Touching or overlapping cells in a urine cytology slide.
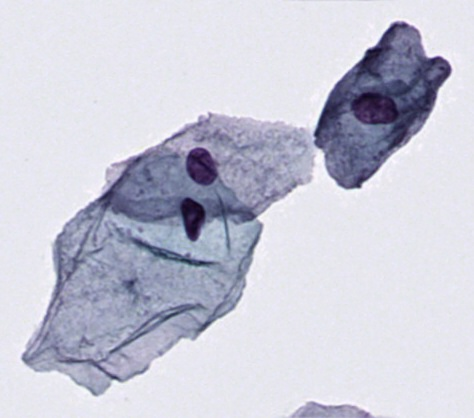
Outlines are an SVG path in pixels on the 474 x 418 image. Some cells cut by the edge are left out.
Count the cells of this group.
Cells identified: 3 superficial squamous cells.
Superficial squamous cell at d="M405 21H399L388 28L377 45L338 82L328 97L315 127L313 138L323 155V166L331 179L345 189H357L370 180L378 168L424 126L435 106L438 91L451 72V65L441 57L431 59L425 54L420 32Z"
Superficial squamous cell at d="M315 141L308 131L278 121H255L249 117H227L213 113L203 115L160 145L113 164L105 171L107 189L101 199L109 209L136 223H157L176 217L185 227L187 235L195 239L205 223L211 219H253L295 187L307 184L313 175Z"
Superficial squamous cell at d="M258 215L236 202L224 186L203 185L189 176L178 188L170 191H144L131 195L114 189L104 192L97 201L76 214L63 227L53 243V266L57 280L45 318L24 349V363L34 371L64 373L95 395H103L114 381H128L145 372L152 362L167 353L174 344L182 339H194L238 303L245 291V275L251 267L253 253L263 235V223Z"